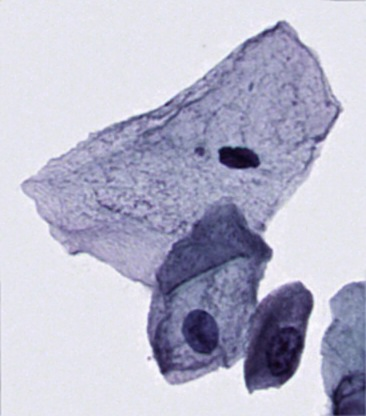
Papanicolaou-stained urine cytology from a healthy person.
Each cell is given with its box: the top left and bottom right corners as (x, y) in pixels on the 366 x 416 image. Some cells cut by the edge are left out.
Superficial squamous epithelial cell at (21, 22), (343, 290)
Superficial squamous epithelial cell at (147, 198), (275, 387)
Superficial squamous epithelial cell at (243, 282), (315, 392)
In this view: 3 superficial squamous cells.